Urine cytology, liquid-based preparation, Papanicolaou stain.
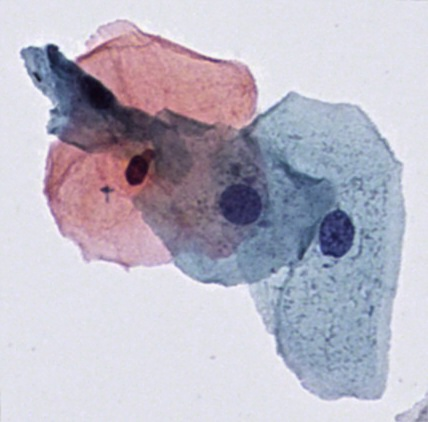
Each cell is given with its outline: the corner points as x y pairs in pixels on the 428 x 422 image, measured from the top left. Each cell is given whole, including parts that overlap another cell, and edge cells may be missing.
- [22 49 22 60 36 89 53 105 53 110 49 112 47 133 56 135 58 139 87 153 130 160 167 195 175 193 192 167 187 143 175 125 167 125 143 111 125 107 112 91 89 76 76 62 60 54 57 46]: superficial squamous epithelial cell
- [107 23 93 33 84 52 74 63 71 78 72 108 60 134 49 147 45 192 52 219 59 232 76 246 84 262 102 260 123 268 156 267 187 254 206 254 219 261 230 255 248 237 268 208 266 172 253 132 256 91 252 72 241 61 224 61 217 56 201 55 157 40 135 23 124 20]: superficial squamous epithelial cell
- [160 111 151 128 156 154 155 167 151 178 135 199 135 209 155 232 175 268 183 276 202 285 233 289 258 284 280 269 304 263 309 257 319 225 335 202 337 188 333 181 294 168 287 160 277 138 266 137 263 133 233 123 207 123 187 119 167 110]: superficial squamous epithelial cell
- [292 90 270 110 210 151 208 162 215 188 215 214 223 227 228 245 244 270 265 328 275 337 277 354 297 380 309 392 326 402 337 402 345 398 376 400 384 393 388 384 388 353 397 275 405 236 406 207 401 184 402 164 387 140 358 105 331 104]: superficial squamous epithelial cell
Cells identified: 4 superficial squamous cells.